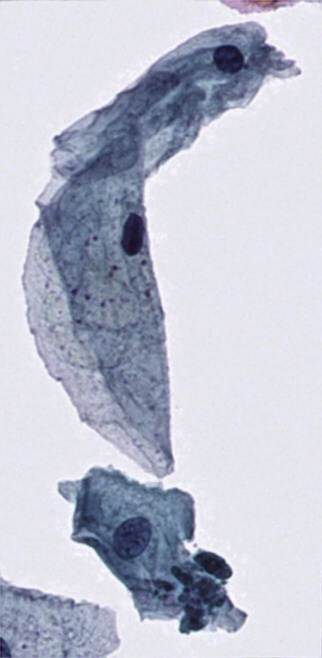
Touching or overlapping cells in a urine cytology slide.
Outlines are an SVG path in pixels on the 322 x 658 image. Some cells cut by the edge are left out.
- d="M299 67L280 50L267 45V34L259 23H233L201 31L154 62L129 89L121 91L111 105L85 115L81 121L57 136L51 155L53 179L97 183L110 177L145 178L191 145L199 129L228 109H240L248 105L267 77H294L299 73Z": superficial squamous cell
- d="M116 137L92 162L59 187L54 197L42 206L41 215L31 229L21 279L27 298V325L35 341L37 355L52 378L65 387L85 423L137 466L155 477L165 479L175 469L171 449L169 359L165 339V317L151 260L147 215L143 202L145 170L135 145L124 137Z": superficial squamous cell
- d="M90 469L81 481L73 485L75 511L71 529L72 539L77 543L91 545L101 555L115 577L130 590L133 603L142 619L168 621L178 618L192 604L199 579V571L185 547L193 539L195 532L193 497L177 487L165 489L157 483H141L113 467Z": superficial squamous cell
3 superficial squamous cells.